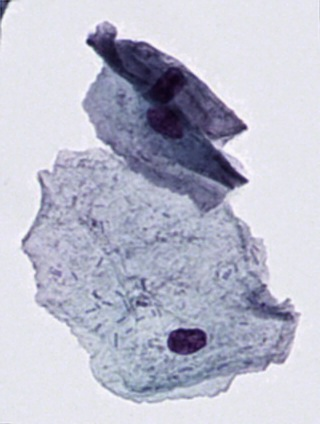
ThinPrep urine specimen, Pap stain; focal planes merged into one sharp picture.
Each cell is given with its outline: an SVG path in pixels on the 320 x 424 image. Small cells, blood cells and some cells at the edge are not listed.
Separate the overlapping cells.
In this view: 3 superficial squamous cells.
- d="M87 31L85 44L114 77L187 136L215 146L218 141L243 139L250 131V126L218 98L197 74L170 54L154 47L131 44L123 40L108 18L100 20Z": superficial squamous epithelial cell
- d="M107 60L81 101L82 110L96 140L111 158L129 172L160 190L183 198L207 221L206 216L215 207L239 195L250 178L205 136L183 108L156 83L114 60Z": superficial squamous epithelial cell
- d="M39 173L38 181L42 190L40 206L22 241V248L34 267L35 302L64 322L90 355V370L105 389L133 402L212 398L226 392L238 374L262 372L272 364L286 362L290 356L300 315L292 303L276 300L268 288L270 274L266 264V248L260 239L253 236L245 221L232 212L230 204L224 200L226 192L220 184L196 176L162 152L140 150L125 156L108 148H90L82 152L62 150L55 159L54 166Z": superficial squamous epithelial cell